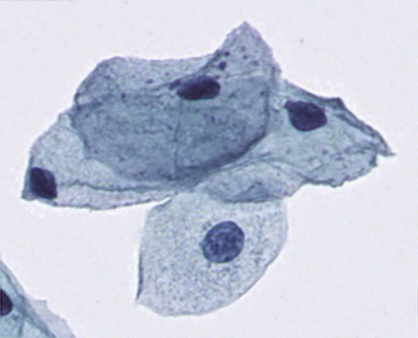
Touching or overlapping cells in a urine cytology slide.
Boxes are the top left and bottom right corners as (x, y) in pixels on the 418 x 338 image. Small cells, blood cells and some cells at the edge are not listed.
- (67, 23), (281, 195): superficial squamous epithelial cell
- (177, 67), (391, 203): superficial squamous epithelial cell
- (20, 65), (273, 212): superficial squamous epithelial cell
- (137, 175), (289, 317): superficial squamous epithelial cell
In this view: 4 superficial squamous cells.